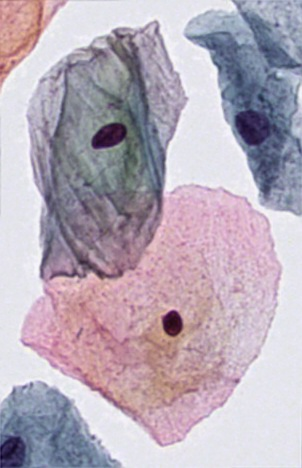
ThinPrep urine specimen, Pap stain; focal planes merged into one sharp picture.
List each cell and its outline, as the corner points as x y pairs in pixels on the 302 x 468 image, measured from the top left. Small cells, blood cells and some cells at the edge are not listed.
1. Superficial squamous epithelial cell: [156 20 142 28 121 26 105 36 97 37 85 47 72 51 46 73 31 96 27 107 31 166 37 188 45 200 41 216 42 268 52 272 77 270 115 278 139 262 159 226 163 190 167 180 167 148 175 134 187 98 167 54 160 24]
2. Superficial squamous epithelial cell: [81 188 76 191 65 210 54 218 51 230 43 242 43 259 39 269 43 293 32 304 23 320 19 334 21 343 49 362 57 372 73 378 121 410 159 446 172 446 186 437 195 424 227 402 265 344 277 312 277 290 283 272 275 253 270 222 254 209 247 198 223 188 209 188 201 184 184 184 166 194 126 192 110 195 94 188]
2 superficial squamous cells.